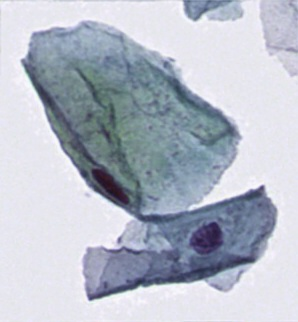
Papanicolaou-stained urine cytology from a healthy person.
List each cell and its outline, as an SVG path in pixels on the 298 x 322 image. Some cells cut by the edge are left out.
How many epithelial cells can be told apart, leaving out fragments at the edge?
2 superficial squamous cells.
Superficial squamous epithelial cell at d="M32 32L27 54L20 63L34 85L46 121L61 151L79 176L104 199L143 221L173 219L203 197L235 161L241 141L237 126L221 108L210 104L186 87L179 64L172 57L142 49L134 44L126 32L96 20H83L72 28L56 25L50 29Z"
Superficial squamous epithelial cell at d="M279 211L264 189H252L239 197L182 213L149 215L131 221L120 234L114 248L97 245L89 247L83 255L81 269L85 279V295L91 299H103L109 295L129 293L155 285L196 281L208 283L217 291L229 292L236 287L243 271L258 262L266 252L273 229L277 225Z"